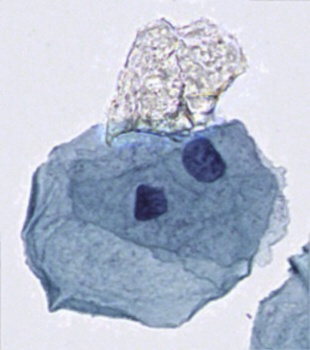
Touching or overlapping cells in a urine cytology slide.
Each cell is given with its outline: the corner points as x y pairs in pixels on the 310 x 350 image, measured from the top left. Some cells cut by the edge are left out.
Superficial squamous cell at [285 171 255 142 239 119 229 118 219 124 185 128 139 142 102 145 74 161 70 168 68 189 71 209 77 220 89 229 119 243 131 245 168 267 185 270 222 288 233 289 246 276 259 271 266 264 262 264 262 247 279 211 285 188]
Superficial squamous cell at [90 127 75 141 55 147 44 164 37 168 31 181 27 219 22 227 21 239 25 260 47 293 47 308 51 313 69 309 94 317 129 319 157 329 175 329 190 320 205 303 227 295 248 277 263 251 268 232 274 227 285 230 287 206 283 197 283 175 260 158 245 133 224 130 185 135 115 129 101 125]
2 superficial squamous cells.